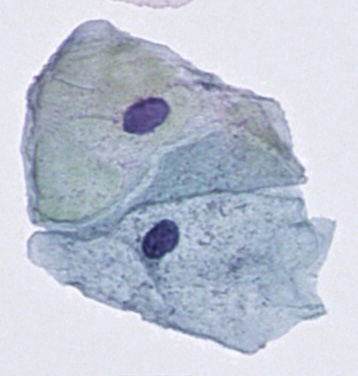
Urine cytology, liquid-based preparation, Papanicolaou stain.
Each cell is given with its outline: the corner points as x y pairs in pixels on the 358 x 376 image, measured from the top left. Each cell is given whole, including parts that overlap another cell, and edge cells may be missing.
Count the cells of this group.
In this view: 2 superficial squamous cells.
- [27 92 27 114 21 139 21 158 27 186 27 214 31 222 43 229 107 230 125 212 135 208 176 202 214 192 241 193 277 186 299 186 307 176 293 154 285 116 273 98 229 86 213 74 197 69 164 45 129 36 106 20 89 20 72 31 39 76 31 82]: superficial squamous cell
- [335 224 327 218 311 218 307 214 305 200 298 188 280 180 278 160 271 150 237 132 218 130 166 155 148 187 129 204 83 224 35 232 27 242 27 254 33 263 49 272 57 282 81 290 87 298 119 310 135 312 151 324 211 340 238 352 254 354 273 338 292 329 297 322 315 320 326 313 317 293 317 280 331 246]: superficial squamous cell